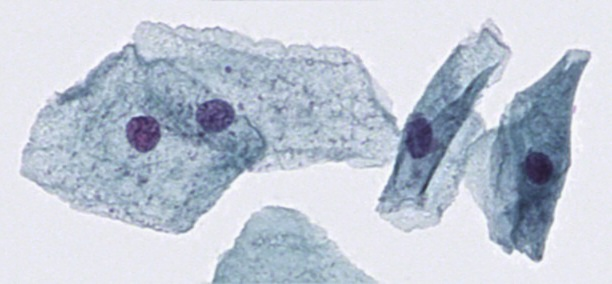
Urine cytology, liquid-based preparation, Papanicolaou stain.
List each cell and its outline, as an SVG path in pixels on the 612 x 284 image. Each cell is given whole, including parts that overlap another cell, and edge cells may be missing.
1. Superficial squamous cell: d="M126 47L134 60L140 90V110L170 136L225 156L241 170L277 172L296 170L322 162H347L355 168H386L390 162H396L402 137L400 124L394 116L389 97L369 74L360 58L338 46L314 48L306 44H294L287 48L272 38L256 42L246 35L222 28H173L161 22H140Z"
2. Superficial squamous cell: d="M491 20H487L433 76L411 109L410 118L402 133L400 151L380 197L378 215L403 232L420 233L440 225L472 168L486 131L485 122L475 114L476 104L486 91L500 82L512 55L501 36L499 26Z"
3. Superficial squamous cell: d="M130 42L102 60L81 82L48 100L33 123L30 138L22 154L21 174L80 212L169 234H186L193 229L201 215L216 204L225 189L246 170L260 168L267 157L268 140L255 121L240 112L226 97L218 94L186 62L175 58H148Z"
4. Superficial squamous cell: d="M582 48L566 52L547 75L512 98L497 127L488 130L474 146L464 176L466 190L474 196L486 214L488 232L493 241L503 251L524 253L533 262H540L544 256L556 206L572 164V127L576 113V91L582 72L592 58Z"
Cells identified: 4 superficial squamous cells.